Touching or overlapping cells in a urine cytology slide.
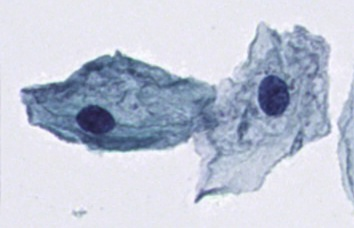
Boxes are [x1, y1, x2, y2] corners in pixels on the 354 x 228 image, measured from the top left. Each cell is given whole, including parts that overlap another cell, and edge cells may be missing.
Superficial squamous cells: [191, 22, 331, 200]; [21, 52, 217, 152]
2 superficial squamous cells.